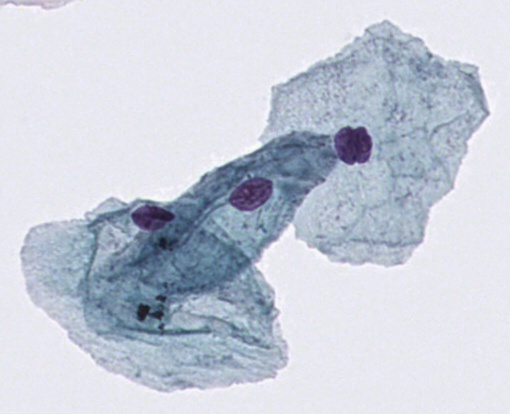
Touching or overlapping cells in a urine cytology slide.
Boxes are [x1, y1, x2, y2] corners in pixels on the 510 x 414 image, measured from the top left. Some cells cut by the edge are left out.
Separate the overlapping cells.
Cells identified: 3 superficial squamous cells.
1. Superficial squamous cell: [258, 19, 491, 268]
2. Superficial squamous cell: [81, 132, 337, 344]
3. Superficial squamous cell: [20, 199, 289, 394]